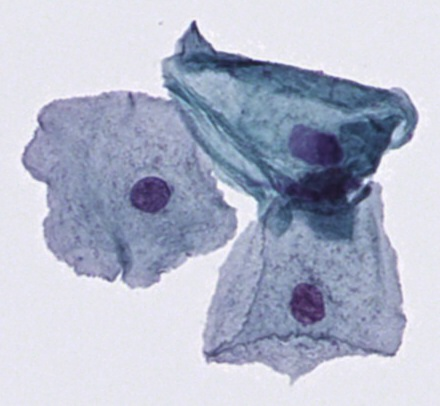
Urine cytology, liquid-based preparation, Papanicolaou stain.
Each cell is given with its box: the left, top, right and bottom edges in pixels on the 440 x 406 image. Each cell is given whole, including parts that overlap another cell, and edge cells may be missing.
Superficial squamous epithelial cell at left=161, top=25, right=418, bottom=221
Superficial squamous epithelial cell at left=22, top=91, right=238, bottom=289
Superficial squamous epithelial cell at left=202, top=171, right=406, bottom=378
In this view: 3 superficial squamous cells.